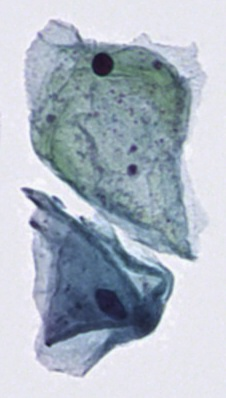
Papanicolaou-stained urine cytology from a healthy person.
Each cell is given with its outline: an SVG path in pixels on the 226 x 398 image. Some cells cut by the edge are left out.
1. Superficial squamous cell: d="M49 22L36 37L25 59L31 145L38 157L63 183L68 184L103 217L134 239L163 253H173L181 258L197 261L200 237L209 223V217L189 193V181L183 164V147L189 135L191 111L207 81V76L197 61L196 47L151 45L146 37H139L129 45L86 41L73 25L62 21Z"
2. Superficial squamous cell: d="M26 189L25 193L35 207L29 221L35 231L33 259L37 269L33 300L41 314V329L35 342V354L40 363L51 371L83 377L111 349L142 339L156 330L175 287L173 273L155 257H139L126 252L111 225L90 219H76L63 209L58 199L38 190Z"
Cells identified: 2 superficial squamous cells.